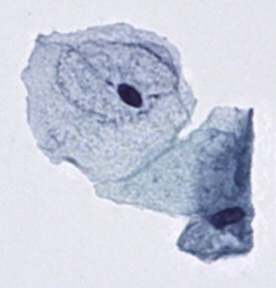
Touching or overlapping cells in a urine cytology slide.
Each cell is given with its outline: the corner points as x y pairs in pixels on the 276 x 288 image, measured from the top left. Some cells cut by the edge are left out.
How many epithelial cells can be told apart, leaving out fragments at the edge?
Cells identified: 2 superficial squamous cells.
1. Superficial squamous epithelial cell: [124 22 94 25 83 31 38 34 28 65 21 72 22 82 27 90 27 122 37 147 47 155 51 165 60 166 64 162 70 162 90 182 126 181 147 167 176 143 181 130 191 123 197 103 181 74 179 52 170 41]
2. Superficial squamous epithelial cell: [251 109 243 111 237 106 214 107 212 113 190 135 166 141 150 150 126 177 99 182 94 186 97 194 117 205 139 210 152 209 175 218 186 215 188 222 182 229 177 248 207 266 229 256 248 254 253 249 251 223 255 216 249 189 254 147]